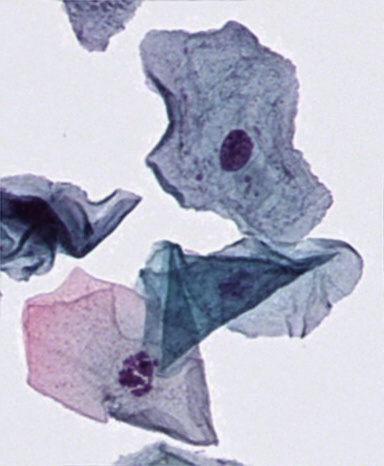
Urine cytology, liquid-based preparation, Papanicolaou stain.
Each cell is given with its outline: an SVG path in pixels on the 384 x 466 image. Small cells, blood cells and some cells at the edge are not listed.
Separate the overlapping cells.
Cells identified: 3 superficial squamous cells.
1. Superficial squamous cell: d="M147 33L140 43V58L146 83L166 101L170 123L160 143L146 158V165L162 189L185 209L214 211L234 221L242 233L259 237L278 247H290L305 238L318 225L334 200L331 192L316 179L304 155L294 146V124L298 110V79L294 64L259 44L253 32L236 21H230L220 29L189 33L182 29H156Z"
2. Superficial squamous cell: d="M368 261L354 245L332 241L297 242L290 247H278L256 238L234 243L206 255L158 241L143 264L140 284L141 292L168 304L176 298L186 301L200 339L199 347L217 329L231 320L230 328L239 335L258 340H278L308 335L327 324L345 296L366 272Z"
3. Superficial squamous cell: d="M26 299L22 312L28 368L26 379L34 390L96 423L118 419L122 423L156 431L194 447L217 446L218 433L210 412L206 365L199 349L200 339L184 299L176 298L166 304L128 286L97 279L80 267L74 268L64 283L51 293Z"